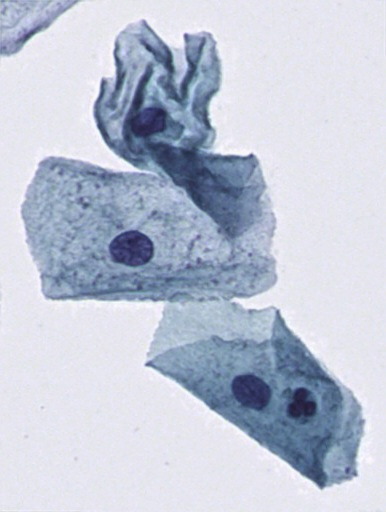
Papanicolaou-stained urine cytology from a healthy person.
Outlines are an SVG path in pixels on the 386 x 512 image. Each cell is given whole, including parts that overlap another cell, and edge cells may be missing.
Superficial squamous cell at d="M127 25L115 40L117 74L112 78L103 76L100 80L101 89L95 105L100 131L112 149L132 167L144 173L169 178L204 217L224 233L231 236L246 233L259 209L258 194L263 186V177L255 155L217 157L210 152L216 131L209 121V107L222 83V68L215 41L193 39L183 35L182 48L176 49L157 37L145 21Z"
Superficial squamous cell at d="M24 192L21 206L22 226L40 269L42 289L54 299L132 300L155 304L244 299L265 292L276 280L273 215L267 189L262 184L238 187L213 186L187 178L146 173H116L85 160L46 156L37 164L33 178Z"
Superficial squamous cell at d="M167 303L160 326L149 347L147 366L182 385L213 411L289 462L296 471L319 487L329 488L357 476V449L365 431L361 406L350 389L331 376L292 333L277 309L271 306L246 308L232 299L180 294Z"
3 superficial squamous cells.